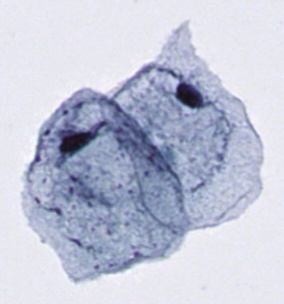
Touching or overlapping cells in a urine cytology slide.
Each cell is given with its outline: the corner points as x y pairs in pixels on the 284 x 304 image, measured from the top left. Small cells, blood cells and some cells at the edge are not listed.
Superficial squamous epithelial cell at [184 22 170 35 154 62 146 64 141 71 111 91 105 101 104 114 110 132 133 162 138 200 144 210 172 229 189 232 230 222 255 201 264 187 260 176 264 148 262 140 248 120 244 104 225 91 214 72 201 60 192 46 190 26]
Superficial squamous epithelial cell at [92 88 80 89 73 93 41 125 34 162 24 172 22 210 30 225 44 242 55 249 69 277 78 283 90 282 107 274 118 274 145 262 165 260 177 252 190 229 182 185 166 154 137 121 108 96]
Cells identified: 2 superficial squamous cells.